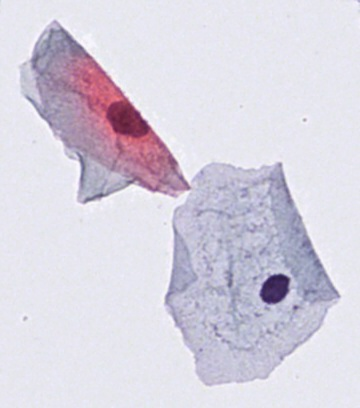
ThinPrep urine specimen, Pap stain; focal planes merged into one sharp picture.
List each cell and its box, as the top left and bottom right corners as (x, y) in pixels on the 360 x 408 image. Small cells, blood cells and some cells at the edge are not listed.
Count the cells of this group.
2 superficial squamous cells.
Superficial squamous cells: (20, 20), (188, 202); (164, 162), (340, 386)